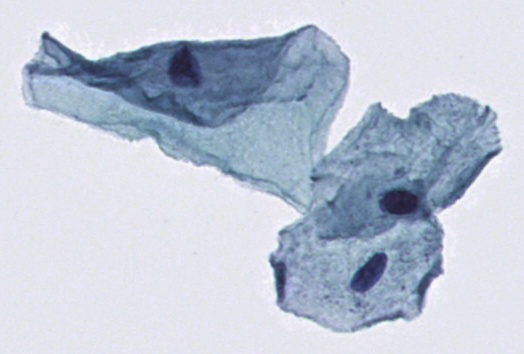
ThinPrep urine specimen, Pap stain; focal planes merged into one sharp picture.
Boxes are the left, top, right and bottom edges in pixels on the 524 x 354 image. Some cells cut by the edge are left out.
1. Superficial squamous cell: left=22, top=25, right=350, bottom=213
2. Superficial squamous cell: left=306, top=93, right=502, bottom=239
3. Superficial squamous cell: left=268, top=175, right=446, bottom=333
3 superficial squamous cells.